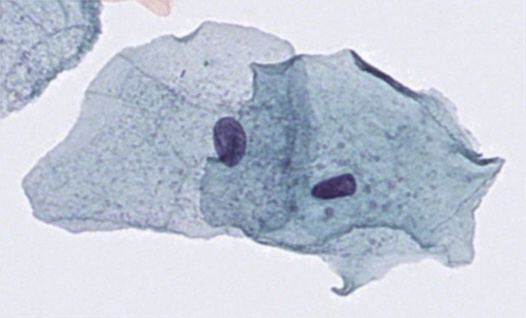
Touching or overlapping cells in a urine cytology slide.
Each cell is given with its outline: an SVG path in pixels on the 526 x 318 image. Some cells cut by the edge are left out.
1. Superficial squamous epithelial cell: d="M292 45L253 27L208 21L186 37L162 35L147 45L128 47L119 52L100 70L83 97L79 119L65 140L45 155L24 179L23 189L33 207L34 215L37 219L72 233L113 231L133 227L185 235L194 239H207L216 235H247L256 241L267 239L289 221L300 196L310 187L313 161L321 146L305 75Z"
2. Superficial squamous epithelial cell: d="M252 67L251 97L232 120L222 127L219 133V154L208 169L203 182L201 206L207 219L227 233L247 235L261 245L278 247L293 253L318 255L339 278V284L335 288L337 295H349L361 286L378 280L393 266L402 263H414L428 257L436 259L446 267L457 268L466 267L473 261L475 210L495 181L503 160L484 156L469 131L460 125L455 105L433 89L413 91L387 73L364 62L351 49L340 50L331 55H295L287 61L258 63Z"
Cells identified: 2 superficial squamous cells.